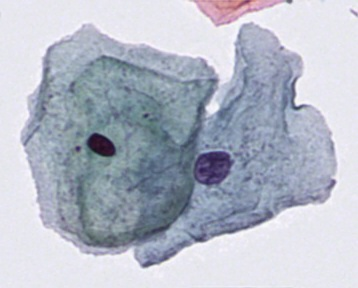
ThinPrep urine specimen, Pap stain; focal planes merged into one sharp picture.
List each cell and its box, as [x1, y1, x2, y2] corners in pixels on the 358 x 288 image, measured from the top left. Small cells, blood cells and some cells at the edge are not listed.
Superficial squamous cell at [21, 24, 219, 256]
Superficial squamous cell at [133, 24, 337, 268]
2 superficial squamous cells.